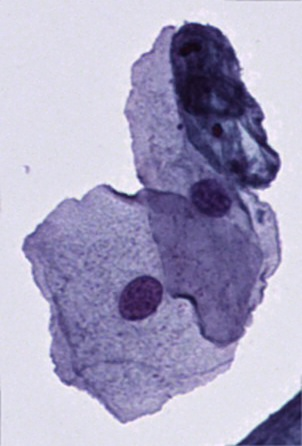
Urine cytology, liquid-based preparation, Papanicolaou stain.
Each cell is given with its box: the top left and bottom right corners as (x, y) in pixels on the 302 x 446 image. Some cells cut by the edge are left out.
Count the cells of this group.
In this view: 3 superficial squamous cells.
Superficial squamous cells: (173, 24), (280, 191); (125, 23), (281, 345); (23, 184), (260, 424)